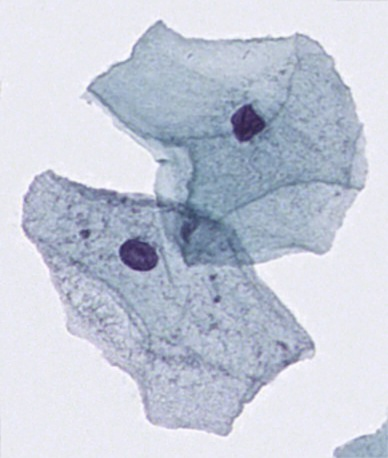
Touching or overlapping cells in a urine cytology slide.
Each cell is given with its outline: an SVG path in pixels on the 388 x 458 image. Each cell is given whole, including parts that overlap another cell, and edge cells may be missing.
Superficial squamous cell at d="M92 81L86 90L87 99L106 110L117 127L126 131L155 157L158 171L154 193L162 223L182 257L194 265H252L290 253L324 255L330 251L334 234L368 179L366 141L353 96L339 77L333 59L308 36L298 33L288 37L206 41L188 39L158 22L136 42L128 60L117 63Z"
Superficial squamous cell at d="M26 191L22 202V229L50 270L52 284L60 295L66 313L67 329L95 344L107 360L134 377L140 390L144 413L151 424L170 429H198L216 435H228L236 417L264 385L273 381L288 365L315 355L316 346L311 337L257 275L241 240L234 230L222 221L188 205L165 201L147 193H118L111 189L88 187L52 171H44L38 175Z"
2 superficial squamous cells.